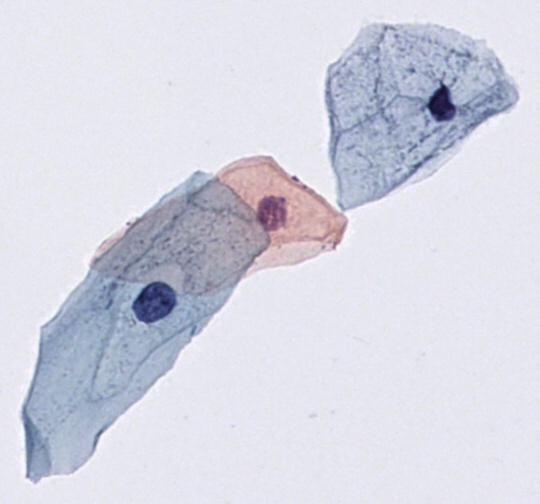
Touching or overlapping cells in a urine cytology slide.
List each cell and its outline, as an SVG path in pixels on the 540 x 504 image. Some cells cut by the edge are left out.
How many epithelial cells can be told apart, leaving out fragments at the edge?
In this view: 3 superficial squamous cells.
1. Superficial squamous epithelial cell: d="M483 41L438 24L374 22L363 27L350 48L326 73L324 102L330 120L328 156L336 176V202L340 208L351 210L381 199L404 184L419 182L432 176L459 151L466 138L479 125L516 104L518 89L493 51Z"
2. Superficial squamous epithelial cell: d="M212 177V204L219 253L226 260L243 263L247 269L267 270L312 260L336 248L346 234L348 220L342 212L280 168L273 158L264 154L234 160Z"
3. Superficial squamous epithelial cell: d="M219 177L204 171L194 172L188 180L161 197L138 220L120 233L107 238L96 248L90 262L89 274L84 282L66 298L54 318L42 327L38 362L21 412L26 432V475L29 481L38 482L50 474H71L79 469L93 455L102 434L120 414L144 396L152 384L168 372L184 346L224 306L234 286L252 270L256 258L269 245L270 237L259 222L254 208Z"